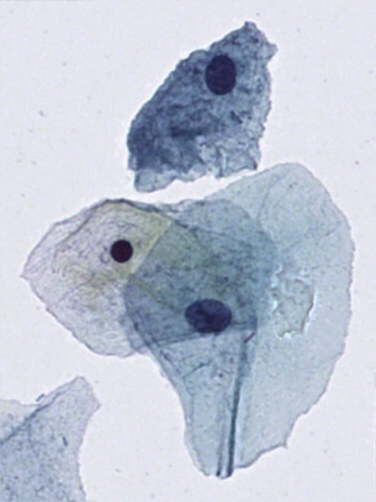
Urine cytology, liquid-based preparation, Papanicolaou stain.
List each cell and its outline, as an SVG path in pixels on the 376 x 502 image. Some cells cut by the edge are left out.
Superficial squamous cell at d="M254 24L242 25L212 46L190 54L177 64L157 94L134 117L126 146L127 164L136 177L134 187L137 192L155 193L176 181L188 183L202 175H214L218 179H225L257 170L262 158L260 139L270 112L272 80L268 63L275 55L276 47Z"
Superficial squamous cell at d="M278 256L270 238L248 213L211 197L204 201H185L178 205H149L128 199H103L50 227L28 256L22 275L46 309L90 350L100 355L130 357L136 353H148L160 347L201 337L220 339L239 347L246 346L276 307Z"
Superficial squamous cell at d="M298 163H281L260 174L232 183L201 201L181 203L178 219L161 234L124 285L122 306L126 336L135 351L153 355L162 375L176 389L184 414V443L197 468L209 477L224 479L234 469L250 466L266 451L283 446L296 419L308 411L326 391L334 363L344 349L350 321L348 295L354 257L350 225L323 184Z"
In this view: 3 superficial squamous cells.